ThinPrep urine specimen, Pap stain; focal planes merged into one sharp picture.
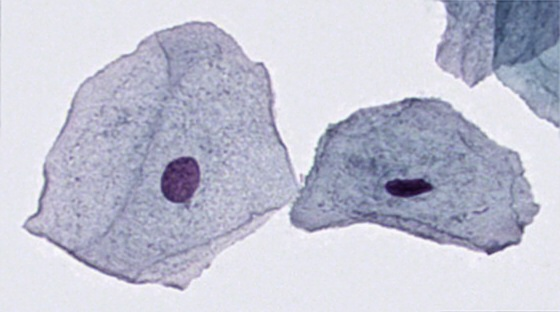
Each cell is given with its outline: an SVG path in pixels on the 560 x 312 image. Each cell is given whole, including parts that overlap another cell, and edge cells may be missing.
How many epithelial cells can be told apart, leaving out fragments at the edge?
2 superficial squamous cells.
- d="M212 22L193 20L158 31L140 42L132 53L116 58L98 74L83 81L72 98L64 127L46 157L42 168L44 188L36 214L24 222L27 231L43 237L82 264L132 284H159L184 290L224 249L256 231L270 214L293 201L298 193V179L292 168L290 155L276 130V99L270 74L264 65L252 62L230 34Z": superficial squamous epithelial cell
- d="M288 212L291 223L305 232H319L370 222L402 230L436 243L453 244L495 254L520 242L524 228L532 222L540 208L532 198L522 161L514 150L492 142L478 126L440 98H404L392 104L356 110L346 120L327 129L317 143L314 164L306 174L300 194Z": superficial squamous epithelial cell